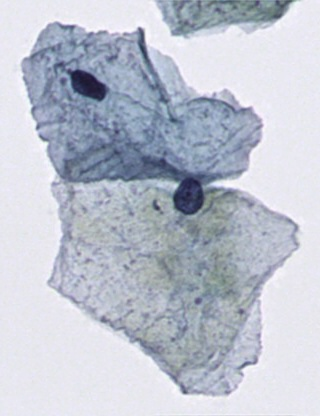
Urine cytology, liquid-based preparation, Papanicolaou stain.
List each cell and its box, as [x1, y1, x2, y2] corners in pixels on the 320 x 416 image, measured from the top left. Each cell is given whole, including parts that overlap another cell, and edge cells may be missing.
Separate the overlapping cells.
In this view: 2 superficial squamous cells.
- [22, 22, 262, 182]: superficial squamous cell
- [48, 136, 300, 396]: superficial squamous cell